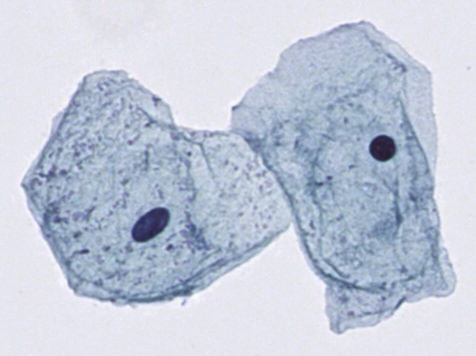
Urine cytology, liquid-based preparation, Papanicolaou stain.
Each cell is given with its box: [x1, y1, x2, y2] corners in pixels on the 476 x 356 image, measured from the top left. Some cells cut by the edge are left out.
- [22, 70, 294, 306]: superficial squamous epithelial cell
- [232, 22, 456, 332]: superficial squamous epithelial cell
2 superficial squamous cells.